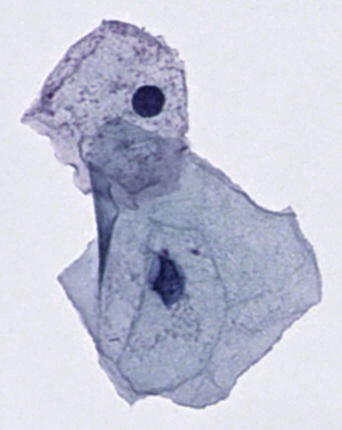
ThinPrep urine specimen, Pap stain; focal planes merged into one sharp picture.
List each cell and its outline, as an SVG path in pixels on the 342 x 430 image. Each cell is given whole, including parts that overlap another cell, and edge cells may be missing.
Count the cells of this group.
In this view: 2 superficial squamous cells.
Superficial squamous cell at d="M105 21L68 49L45 79L37 101L23 114L21 121L51 141L57 159L77 169L75 184L80 190L96 193L122 209L165 197L178 185L184 159L189 153L185 67L180 55L161 37L149 34L131 23Z"
Superficial squamous cell at d="M115 119L105 123L94 134L83 155L82 173L89 192L93 193L99 237L76 261L60 272L57 281L94 340L100 366L123 399L135 403L143 397L163 395L179 406L205 409L228 398L238 378L273 347L289 326L318 304L323 295V285L317 258L301 233L297 215L292 209L285 207L269 211L259 207L228 176L203 157L195 155L185 141L157 137L141 129L135 122Z"